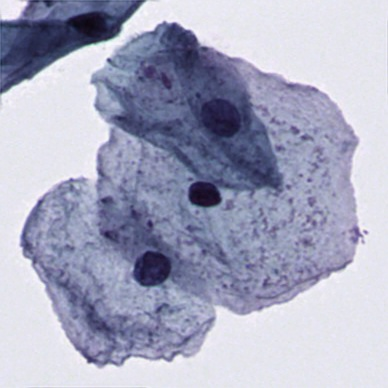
Urine cytology, liquid-based preparation, Papanicolaou stain.
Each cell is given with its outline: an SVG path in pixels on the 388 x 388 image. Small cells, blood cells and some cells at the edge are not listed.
- d="M93 76L97 112L110 126L170 151L179 157L197 178L230 190H256L272 186L280 175L278 155L274 150L272 136L246 88L243 60L230 58L216 49L201 46L193 33L178 23L165 22L152 32L130 38L111 54L104 67Z": superficial squamous cell
- d="M198 54L189 67L197 93L182 113L165 118H143L126 114L113 123L112 134L100 147L96 158L98 222L105 240L133 262L141 278L150 280L166 276L211 305L222 306L244 316L293 299L332 273L346 268L351 262L360 238L356 200L350 182L352 158L358 139L334 102L318 89L308 84L289 82L278 74L251 70L244 64L221 60L207 61Z": superficial squamous cell
- d="M50 188L30 212L22 230L20 248L45 284L54 313L79 353L95 366H120L134 356L146 360H173L196 355L216 323V310L210 299L208 282L204 274L182 257L157 229L144 202L103 179L94 181L88 178H70Z": superficial squamous cell
Cells identified: 3 superficial squamous cells.